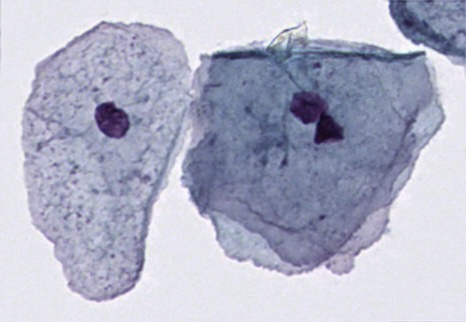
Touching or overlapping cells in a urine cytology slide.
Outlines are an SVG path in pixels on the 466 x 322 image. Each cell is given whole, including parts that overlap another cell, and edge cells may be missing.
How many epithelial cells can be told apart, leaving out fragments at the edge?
Cells identified: 2 superficial squamous cells.
- d="M424 52L393 53L365 43L311 39L306 33L297 32L280 36L270 46L250 43L246 46L221 49L201 58L191 79L194 92L187 109L191 145L183 157L181 181L200 215L214 225L217 241L229 257L284 275H300L327 264L339 255L356 256L387 231L390 205L412 174L421 149L445 119L436 75Z": superficial squamous cell
- d="M147 23L103 21L40 62L35 68L33 87L21 115V146L25 155L23 179L27 185L32 223L52 241L55 255L63 265L69 289L91 301H110L132 290L139 281L153 207L169 179L171 166L181 151L191 123L193 86L185 49L173 33L163 27Z": superficial squamous cell